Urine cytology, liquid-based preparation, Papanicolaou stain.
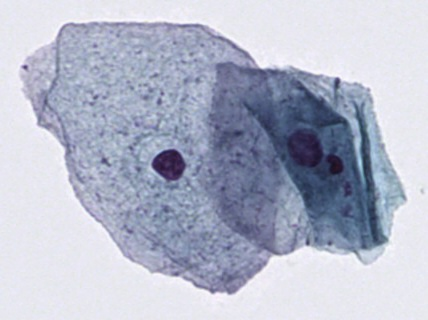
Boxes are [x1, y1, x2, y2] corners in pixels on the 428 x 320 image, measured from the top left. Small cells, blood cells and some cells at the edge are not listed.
Superficial squamous epithelial cell at [20, 22, 306, 294]
Superficial squamous epithelial cell at [202, 64, 406, 264]
2 superficial squamous cells.